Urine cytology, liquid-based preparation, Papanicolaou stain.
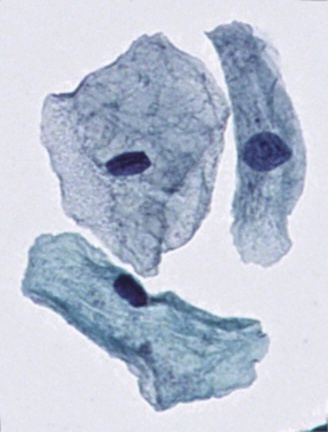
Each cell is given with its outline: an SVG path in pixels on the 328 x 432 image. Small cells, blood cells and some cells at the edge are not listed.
1. Superficial squamous cell: d="M229 22L210 30L208 38L220 56L232 102V134L236 160L230 229L234 244L244 261L257 266H274L292 248L288 219L303 194L306 182V144L294 106L282 84L276 48L268 41L256 38L249 25L243 22Z"
2. Superficial squamous cell: d="M159 32L138 38L126 54L103 69L87 75L72 93L47 95L42 106L40 140L50 154V166L60 180L62 208L67 217L93 234L119 261L148 278L159 270L162 254L167 250L184 246L209 214L212 188L224 152V137L230 118V105L208 68L198 58L175 47Z"
3. Superficial squamous cell: d="M33 244L22 280V292L32 302L58 312L92 342L100 344L112 357L125 363L137 378L140 394L152 407L164 412L184 402L222 398L253 384L256 379V367L270 348V341L258 320L215 316L188 304L177 293L168 290L150 293L139 279L113 263L104 250L90 244L78 232L44 234Z"
3 superficial squamous cells.